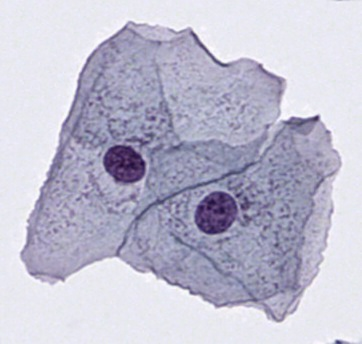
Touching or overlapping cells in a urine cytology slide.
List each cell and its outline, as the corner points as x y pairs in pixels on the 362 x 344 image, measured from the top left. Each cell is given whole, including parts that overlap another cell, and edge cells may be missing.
- [287 81 267 72 251 58 224 63 208 51 193 28 184 28 176 32 171 28 130 22 94 50 79 74 73 104 61 126 59 146 47 178 41 186 37 204 27 222 27 239 21 252 27 272 41 282 52 284 62 281 87 264 109 256 119 256 125 260 132 248 155 230 159 221 159 208 165 200 181 192 217 182 225 176 249 168 259 160 271 142 279 120 281 100]: superficial squamous epithelial cell
- [329 130 317 117 307 116 282 120 273 125 260 141 234 146 206 138 180 143 166 149 153 160 151 166 151 200 129 226 117 250 117 256 137 271 151 272 167 284 187 290 219 308 255 306 263 310 269 320 283 322 297 310 305 288 319 273 327 246 327 234 333 216 333 180 341 166 341 158 331 144]: superficial squamous epithelial cell
2 superficial squamous cells.